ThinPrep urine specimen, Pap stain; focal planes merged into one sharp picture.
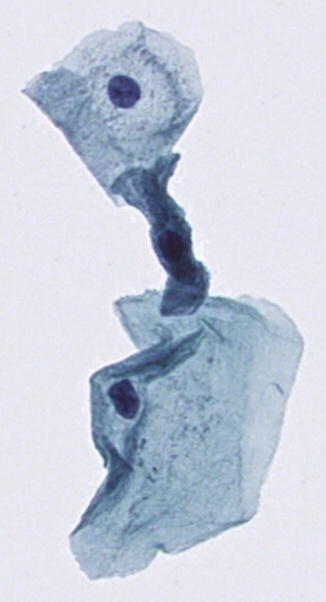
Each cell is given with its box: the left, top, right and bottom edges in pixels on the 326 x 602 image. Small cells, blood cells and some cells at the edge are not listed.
Superficial squamous epithelial cell at left=23, top=21, right=203, bottom=203
Superficial squamous epithelial cell at left=115, top=151, right=209, bottom=319
Superficial squamous epithelial cell at left=69, top=281, right=303, bottom=579
3 superficial squamous cells.